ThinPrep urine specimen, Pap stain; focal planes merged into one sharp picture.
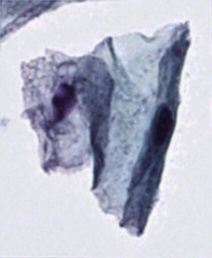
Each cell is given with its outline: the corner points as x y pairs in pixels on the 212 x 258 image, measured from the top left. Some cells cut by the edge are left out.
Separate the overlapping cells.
In this view: 2 superficial squamous cells.
Superficial squamous epithelial cell at [46 51 42 57 20 65 20 75 24 81 22 116 37 133 43 169 48 173 77 173 98 159 106 143 112 105 110 69 95 55 72 58 58 51]
Superficial squamous epithelial cell at [186 23 166 25 152 35 128 33 107 37 98 43 90 55 80 59 76 71 76 87 90 127 94 195 102 211 114 215 124 230 136 237 144 233 149 215 158 201 164 157 172 141 180 109 180 77 190 45 190 27]